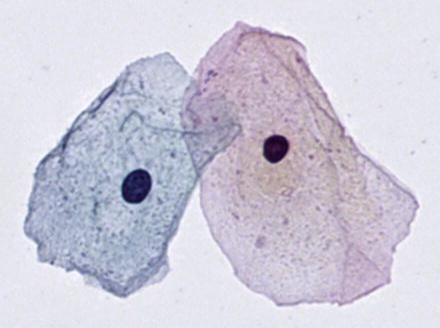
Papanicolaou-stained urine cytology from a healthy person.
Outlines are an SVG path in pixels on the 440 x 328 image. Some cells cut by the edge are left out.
1. Superficial squamous epithelial cell: d="M239 22L231 27L196 65L182 94L180 129L188 156L198 174L202 212L214 240L229 260L238 279L250 289L264 294L279 306L348 304L390 282L392 252L410 232V225L418 211L417 198L388 170L360 152L310 72L306 50L299 41L291 36Z"
2. Superficial squamous epithelial cell: d="M169 52L154 54L128 65L115 83L79 115L60 143L40 160L34 173L24 233L36 242L39 260L44 264L78 272L89 284L115 296H129L144 286L157 284L166 278L170 268L168 246L180 226L198 179L205 167L238 134V117L234 106L225 97L208 92L197 85Z"
2 superficial squamous cells.